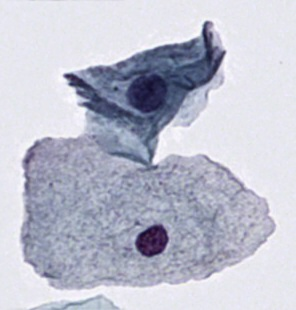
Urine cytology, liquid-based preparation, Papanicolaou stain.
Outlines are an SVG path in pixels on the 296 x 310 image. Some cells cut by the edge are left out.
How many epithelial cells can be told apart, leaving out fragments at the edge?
In this view: 2 superficial squamous cells.
- d="M213 24H205L202 35L197 39L142 51L112 65L88 67L68 73L64 79L76 91L78 105L86 111V132L112 155L128 157L140 163H152L158 133L168 125L188 126L207 104L209 93L224 83V76L220 71L224 61V49Z": superficial squamous cell
- d="M22 160V255L28 264L57 289H90L100 285L150 287L159 283L180 285L188 281L208 279L220 270L251 256L276 229V221L270 214V207L265 199L249 190L231 170L204 155H170L157 165H150L123 154L110 134L88 131L84 135L68 139L44 137L31 146Z": superficial squamous cell